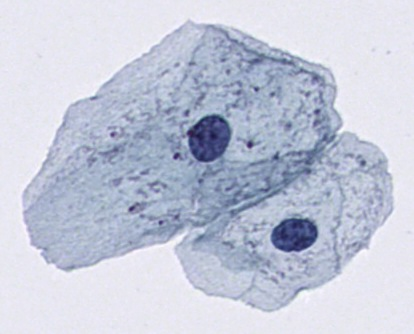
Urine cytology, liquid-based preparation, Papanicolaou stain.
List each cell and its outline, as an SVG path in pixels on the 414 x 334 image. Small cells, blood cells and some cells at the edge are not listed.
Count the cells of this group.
In this view: 2 superficial squamous cells.
Superficial squamous epithelial cell at d="M330 70L273 48L239 29L225 25L187 22L157 43L150 52L123 68L95 96L72 104L65 111L47 159L23 193V219L30 241L42 252L47 262L66 271H74L102 259L118 257L155 243L167 242L187 229L212 227L223 221L237 206L263 199L301 181L323 159L343 125L342 117L333 105L337 97V85Z"
Superficial squamous epithelial cell at d="M385 156L369 141H363L356 134L343 131L315 146L287 151L279 157L251 164L239 174L234 185L207 207L200 228L185 235L178 244L177 257L183 265L185 275L193 285L208 295L243 301L268 313L283 308L301 291L316 289L329 283L345 269L354 256L369 246L374 233L393 211V181Z"